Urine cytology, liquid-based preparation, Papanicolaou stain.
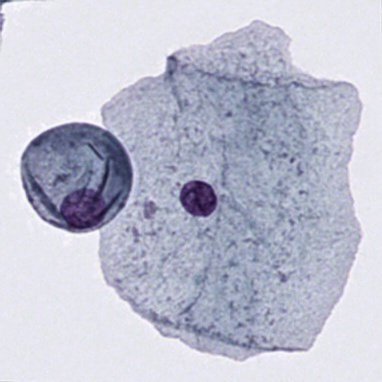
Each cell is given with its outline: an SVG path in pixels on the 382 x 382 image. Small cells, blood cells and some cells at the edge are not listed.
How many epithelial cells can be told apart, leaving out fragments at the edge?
2 superficial squamous cells.
- d="M59 125L32 140L23 152V189L31 207L49 224L69 233H92L116 216L127 203L133 185L132 163L125 147L103 128L89 123Z": superficial squamous cell
- d="M263 21H254L243 29L226 33L209 45H193L171 53L163 75L144 77L125 87L106 102L101 110V120L106 127L103 151L113 176L109 190L113 214L99 233V260L104 278L135 313L155 325L163 336L181 339L197 351L221 355L234 361H245L258 353L269 351L305 353L311 349L329 313L341 298L361 240V229L355 217L347 179V163L353 151V133L361 117L359 93L347 81L318 79L295 68L289 54L291 44L287 33Z": superficial squamous cell